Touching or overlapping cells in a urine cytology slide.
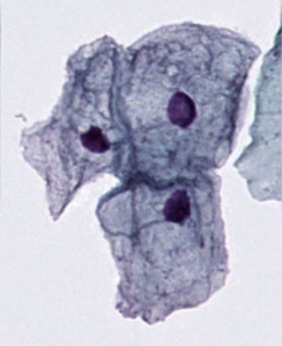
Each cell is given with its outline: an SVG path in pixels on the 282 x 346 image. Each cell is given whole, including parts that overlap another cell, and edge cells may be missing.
- d="M253 41L227 27L186 21L176 25H164L120 51L113 71V120L123 135L115 157V173L122 181H149L167 185L175 179L217 169L227 161L234 149L237 134L245 123L249 107L247 77L259 55V49Z": superficial squamous epithelial cell
- d="M113 37L103 36L89 42L68 58L65 65L67 80L56 107L47 119L31 125L21 136L23 158L43 177L47 209L54 219L60 218L75 193L86 183L109 173H115L121 181L142 178L137 166V145L127 104V91L135 75V65L129 51Z": superficial squamous epithelial cell
- d="M212 169L191 167L173 177H156L135 171L100 199L95 209L107 237L113 261L121 273L115 305L117 311L128 319H141L147 324L155 325L179 309L205 303L226 283L229 277V251L221 215V177Z": superficial squamous epithelial cell
Cells identified: 3 superficial squamous cells.